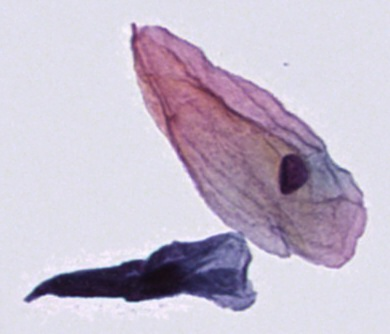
Touching or overlapping cells in a urine cytology slide.
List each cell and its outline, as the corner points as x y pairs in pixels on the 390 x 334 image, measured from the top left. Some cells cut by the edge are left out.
- [134 26 131 53 141 97 153 121 173 145 203 201 225 224 275 256 296 255 313 264 332 269 346 264 354 255 357 240 365 231 367 210 362 191 347 169 333 163 319 135 291 113 273 93 255 82 215 66 197 46 181 40 158 25]: superficial squamous epithelial cell
- [253 253 246 241 235 233 224 233 195 243 170 243 155 251 147 261 130 261 117 267 83 269 51 277 38 285 27 299 35 301 47 295 120 297 130 303 168 299 187 293 213 301 230 311 245 311 254 306 257 299 256 291 249 281 249 265]: superficial squamous epithelial cell
In this view: 2 superficial squamous cells.